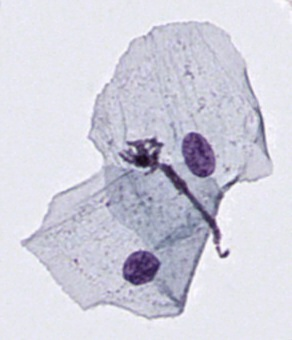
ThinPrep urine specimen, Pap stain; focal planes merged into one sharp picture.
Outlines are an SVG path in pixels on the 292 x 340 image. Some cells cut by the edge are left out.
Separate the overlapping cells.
Cells identified: 2 superficial squamous cells.
- d="M209 22L162 24L132 40L120 59L112 80L99 93L94 103L88 136L106 158L102 174L106 179L108 208L145 245L156 250L175 242L202 238L213 231L215 214L223 194L240 182L260 180L270 176L274 170L266 144L259 102L252 92L244 58L235 49L228 34Z": superficial squamous cell
- d="M217 187L208 178L188 168L158 158L133 164L109 162L90 179L56 194L48 206L42 226L33 235L22 240V246L47 267L59 287L80 308L89 310L108 304L151 320L175 318L186 308L192 278L203 256L206 242L218 234L214 223L220 204Z": superficial squamous cell